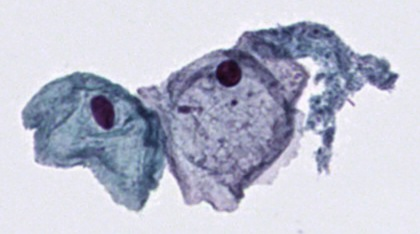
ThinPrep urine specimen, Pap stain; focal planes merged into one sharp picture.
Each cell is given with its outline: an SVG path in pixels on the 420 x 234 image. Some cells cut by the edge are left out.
- d="M292 57H260L236 47L216 49L174 71L162 86L142 87L136 95L143 105L146 117V139L164 151L168 168L188 204L197 205L204 201L220 213H232L238 209L250 185L269 184L275 179L281 166L293 158L306 125L302 112L296 109V103L308 82V71Z": superficial squamous epithelial cell
- d="M44 86L28 102L22 113V125L34 133V159L46 167H86L106 187L117 204L140 211L162 178L168 153V137L160 114L122 86L92 73H74Z": superficial squamous epithelial cell
In this view: 2 superficial squamous cells.